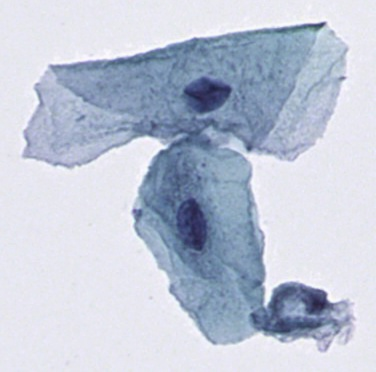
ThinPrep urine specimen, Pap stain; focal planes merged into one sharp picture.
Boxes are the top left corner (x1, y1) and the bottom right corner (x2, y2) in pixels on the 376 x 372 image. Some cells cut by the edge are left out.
- x1=24, y1=24, x2=348, y2=168: superficial squamous cell
- x1=132, y1=136, x2=266, y2=344: superficial squamous cell
Cells identified: 2 superficial squamous cells.